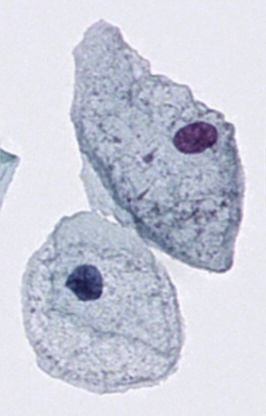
ThinPrep urine specimen, Pap stain; focal planes merged into one sharp picture.
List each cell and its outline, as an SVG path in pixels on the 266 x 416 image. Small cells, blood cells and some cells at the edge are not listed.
1. Superficial squamous epithelial cell: d="M95 22L73 50L75 86L70 111L83 157V181L90 207L103 214L113 212L118 223L134 229L149 246L191 267L216 274L229 271L235 257V240L243 219L245 174L234 127L221 113L196 100L185 84L154 74L145 58L124 41L121 32L104 20Z"
2. Superficial squamous epithelial cell: d="M65 216L42 247L33 254L23 274V326L35 350L39 367L49 376L96 394H119L132 388L157 386L177 372L185 341V324L177 291L169 274L140 235L130 226L122 222H111L93 212Z"
Cells identified: 2 superficial squamous cells.